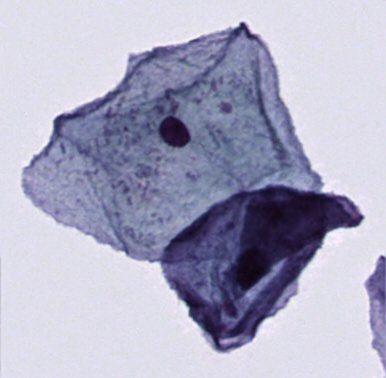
Papanicolaou-stained urine cytology from a healthy person.
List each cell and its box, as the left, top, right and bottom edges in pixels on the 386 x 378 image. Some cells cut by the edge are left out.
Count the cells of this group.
Cells identified: 2 superficial squamous cells.
Superficial squamous cells: left=21, top=24, right=323, bottom=263; left=161, top=185, right=363, bottom=353